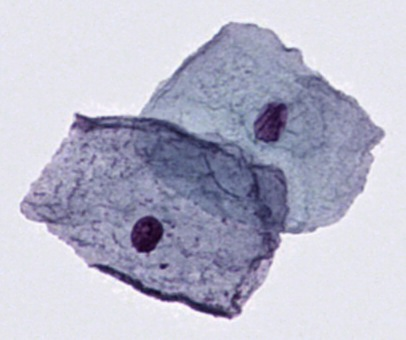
ThinPrep urine specimen, Pap stain; focal planes merged into one sharp picture.
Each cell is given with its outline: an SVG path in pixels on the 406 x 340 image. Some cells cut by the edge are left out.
Superficial squamous cell at d="M225 24L213 40L193 52L172 77L155 88L142 116L133 127L141 154L164 184L190 197L205 210L223 218L241 220L257 228L286 234H309L318 228L335 224L343 218L365 185V178L373 163L371 148L383 138L385 132L370 121L356 100L333 88L318 72L308 68L302 54L295 48L285 46L275 32L245 22Z"
Superficial squamous cell at d="M75 117L53 160L46 165L21 203L23 215L33 222L44 224L51 234L65 240L93 269L123 281L145 296L163 302H180L198 312L226 320L237 318L248 300L265 282L281 236L287 230L289 204L287 186L282 173L269 166L253 164L230 146L203 140L163 120L131 116Z"
2 superficial squamous cells.